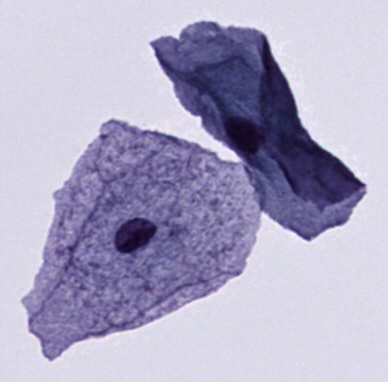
Urine cytology, liquid-based preparation, Papanicolaou stain.
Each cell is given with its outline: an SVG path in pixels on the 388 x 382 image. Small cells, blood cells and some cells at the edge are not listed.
Superficial squamous cell at d="M153 40L154 53L161 68L174 83L178 101L186 111L199 116L209 136L228 145L248 165L258 201L270 219L278 221L308 241L319 236L324 229L345 224L352 213V207L365 195L366 185L343 162L310 137L300 121L290 85L272 54L265 34L249 27H222L218 23L202 21L188 25L176 37L166 35Z"
Superficial squamous cell at d="M252 171L240 162L224 159L192 141H182L166 133L142 131L120 119L106 121L97 137L76 161L69 179L54 194V218L44 245L42 267L36 275L32 291L22 301L28 313L30 333L39 338L45 357L54 361L72 343L82 339L130 331L152 323L192 300L212 294L232 277L240 275L256 241V231L262 219V201Z"
Cells identified: 2 superficial squamous cells.